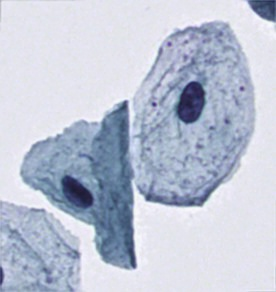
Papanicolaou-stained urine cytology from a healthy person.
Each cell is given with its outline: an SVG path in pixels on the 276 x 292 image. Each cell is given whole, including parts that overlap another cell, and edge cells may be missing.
- d="M220 20L182 28L165 39L155 64L138 88L132 102V134L117 150L114 158L117 166L133 179L140 196L148 202L182 208L203 205L220 184L229 181L236 174L250 144L256 124L254 85L248 61L232 28Z": superficial squamous epithelial cell
- d="M118 102L100 122L79 120L62 133L36 142L26 152L20 166V177L30 187L45 195L58 209L88 223L96 230V251L103 261L123 270H134L136 250L132 186L134 169L130 159V105L128 102Z": superficial squamous epithelial cell
2 superficial squamous cells.